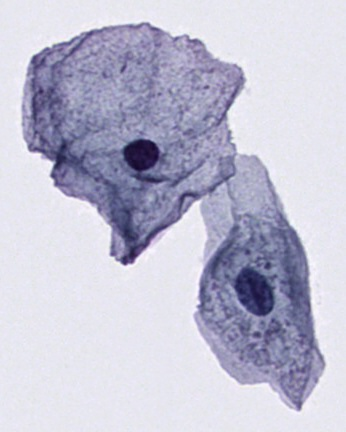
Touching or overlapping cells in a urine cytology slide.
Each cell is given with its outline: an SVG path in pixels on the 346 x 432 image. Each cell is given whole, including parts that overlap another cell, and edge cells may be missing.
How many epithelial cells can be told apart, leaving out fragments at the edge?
2 superficial squamous cells.
- d="M144 22L90 30L69 42L45 49L31 60L25 84L24 127L27 146L54 161L51 180L58 189L72 198L86 200L97 208L105 222L113 228L109 250L112 256L123 264H131L190 205L230 176L237 152L231 128L227 124V110L245 84L242 69L234 64L216 60L200 40L191 36L173 38Z": superficial squamous cell
- d="M231 153L215 167L211 182L201 195L199 210L207 230V246L194 319L199 332L227 374L241 384L266 382L290 409L299 410L325 370V359L317 344L311 310L309 264L299 236L291 227L262 161L251 154Z": superficial squamous cell